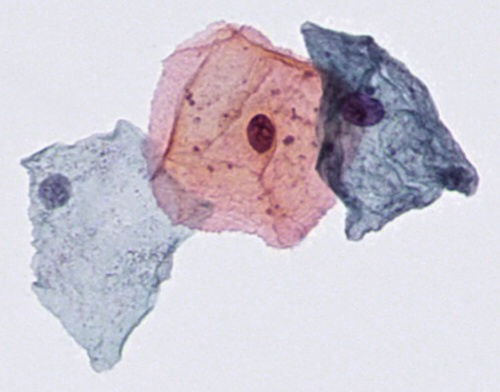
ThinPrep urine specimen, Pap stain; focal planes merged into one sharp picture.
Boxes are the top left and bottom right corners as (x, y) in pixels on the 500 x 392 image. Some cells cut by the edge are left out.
Superficial squamous cells: (300, 22), (480, 240); (142, 21), (366, 250); (22, 120), (212, 372)
Cells identified: 3 superficial squamous cells.